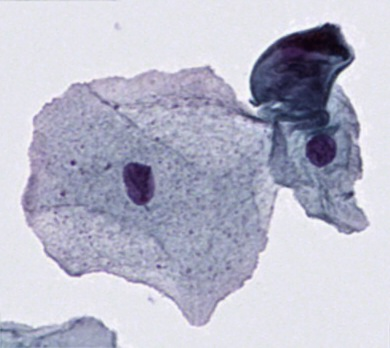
Touching or overlapping cells in a urine cytology slide.
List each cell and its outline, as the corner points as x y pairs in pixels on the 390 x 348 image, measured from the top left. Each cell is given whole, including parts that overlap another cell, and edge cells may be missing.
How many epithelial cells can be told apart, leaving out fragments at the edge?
In this view: 3 superficial squamous cells.
Superficial squamous epithelial cell at [338 21 287 36 269 47 261 56 253 72 253 96 250 99 254 106 260 107 257 116 277 124 288 134 296 134 304 128 323 126 329 122 329 94 339 77 356 58 356 50 345 38 343 27]
Superficial squamous epithelial cell at [303 82 282 102 263 106 259 112 271 126 269 167 273 180 293 190 297 202 309 217 327 222 345 234 358 234 369 226 369 220 355 195 355 188 363 175 359 118 342 87 333 80]
Superficial squamous epithelial cell at [73 85 63 96 45 104 33 120 33 138 29 147 31 172 21 196 21 206 29 227 40 238 48 257 70 276 108 272 131 282 153 286 181 308 191 325 205 326 219 300 250 279 257 268 259 254 269 240 269 223 277 194 274 169 283 157 283 145 269 114 264 110 257 111 239 99 232 87 211 66 198 66 171 74 151 70 133 78 112 76]